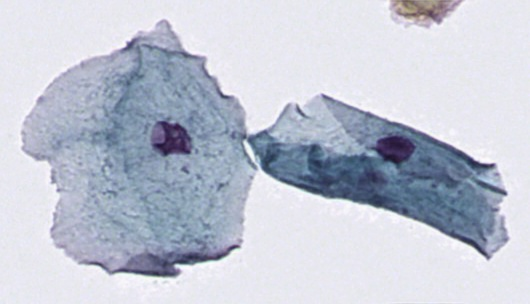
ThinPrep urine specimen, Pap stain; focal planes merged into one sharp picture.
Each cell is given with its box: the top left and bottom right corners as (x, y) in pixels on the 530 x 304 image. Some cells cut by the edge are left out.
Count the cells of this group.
In this view: 2 superficial squamous cells.
Superficial squamous cell at (21, 20), (257, 274)
Superficial squamous cell at (249, 94), (509, 256)